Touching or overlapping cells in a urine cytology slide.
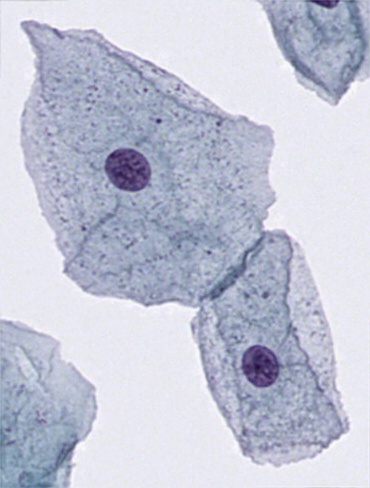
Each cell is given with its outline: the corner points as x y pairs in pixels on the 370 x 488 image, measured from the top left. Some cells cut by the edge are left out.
- [21 22 21 28 35 53 35 80 21 118 21 146 25 167 34 180 41 210 54 230 58 248 65 256 63 270 66 275 88 294 126 298 146 306 163 302 201 306 228 289 241 276 247 260 260 244 264 235 265 216 275 201 267 174 275 147 272 131 245 116 221 110 171 73 155 66 153 62 115 47 96 30 58 30 35 20]: superficial squamous epithelial cell
- [269 230 246 252 233 274 222 281 200 306 191 322 191 332 199 348 212 398 233 430 244 454 256 464 285 466 319 455 349 430 349 419 337 388 333 336 305 255 287 233]: superficial squamous epithelial cell
Cells identified: 2 superficial squamous cells.